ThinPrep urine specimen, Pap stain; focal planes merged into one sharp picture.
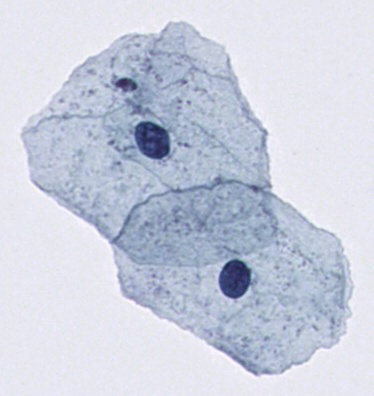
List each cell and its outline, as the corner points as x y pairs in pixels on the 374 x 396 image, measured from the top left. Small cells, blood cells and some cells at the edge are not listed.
1. Superficial squamous cell: [127 34 111 44 105 52 75 68 46 107 23 126 21 140 25 144 32 182 61 205 94 225 115 250 125 252 141 262 189 266 217 264 233 256 244 256 269 246 277 236 275 212 279 200 270 192 267 133 241 92 225 48 205 39 186 22 169 23 158 34]
2. Superficial squamous cell: [134 207 113 242 122 295 149 308 159 317 181 326 213 348 223 351 253 375 278 376 293 365 307 361 319 348 331 348 345 334 351 316 349 300 353 284 341 241 333 233 307 221 297 210 280 201 267 189 227 178 207 186 163 192]
In this view: 2 superficial squamous cells.